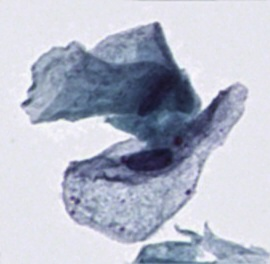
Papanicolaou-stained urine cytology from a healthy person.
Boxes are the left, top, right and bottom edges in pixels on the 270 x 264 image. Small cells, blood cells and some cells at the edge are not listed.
Superficial squamous cell at left=23, top=22, right=202, bottom=146
Superficial squamous cell at left=61, top=83, right=247, bottom=244
Cells identified: 2 superficial squamous cells.